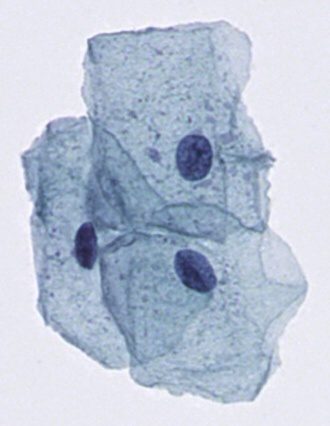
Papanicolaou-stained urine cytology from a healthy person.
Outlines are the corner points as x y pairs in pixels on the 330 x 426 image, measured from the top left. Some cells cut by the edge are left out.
1. Superficial squamous cell: [225 21 101 33 88 42 83 60 85 79 81 96 93 127 93 188 101 212 119 227 129 231 165 229 213 241 229 238 239 231 255 233 267 227 271 212 267 195 268 172 275 157 264 147 259 132 241 101 251 65 249 37]
2. Superficial squamous cell: [51 121 39 139 22 155 26 189 34 201 31 236 39 285 38 311 46 324 65 341 108 369 125 369 132 363 157 359 181 345 197 319 210 306 215 293 217 271 196 247 197 241 200 239 222 240 245 229 220 205 198 202 168 204 163 201 116 133 99 121 89 117 61 117]
3. Superficial squamous cell: [158 203 151 209 141 227 119 238 110 246 101 265 101 296 129 347 131 375 142 387 163 389 173 395 196 395 217 403 253 401 273 371 279 367 280 335 307 295 305 275 284 240 264 227 250 229 242 225 235 215 217 203]
In this view: 3 superficial squamous cells.